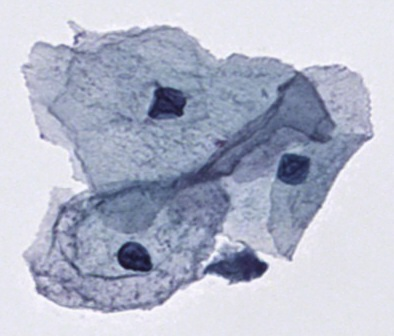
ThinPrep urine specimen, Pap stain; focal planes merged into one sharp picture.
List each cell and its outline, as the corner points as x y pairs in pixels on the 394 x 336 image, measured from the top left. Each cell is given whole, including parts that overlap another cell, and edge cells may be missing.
Superficial squamous cell at [312 85 292 66 270 56 249 58 234 54 219 60 184 30 166 24 102 34 79 30 71 46 37 43 23 65 23 76 41 138 63 146 71 152 73 176 92 188 104 206 109 220 119 230 129 234 139 233 180 189 217 182 239 174 258 155 264 155 269 162 273 162 293 140 317 138 322 135 327 122 319 96]
Superficial squamous cell at [340 64 310 66 293 74 284 84 271 110 239 130 202 169 182 179 176 186 178 190 206 190 212 194 211 208 217 227 229 240 245 244 257 252 291 260 308 225 323 206 339 172 355 152 372 138 371 97 368 88 357 72]
Superficial squamous cell at [216 177 209 170 203 170 179 180 119 182 78 194 65 186 57 187 51 192 49 209 41 222 35 242 25 251 25 262 32 273 36 290 45 298 65 308 85 308 109 314 122 310 157 308 176 291 199 280 207 268 227 208 225 194]
In this view: 3 superficial squamous cells.